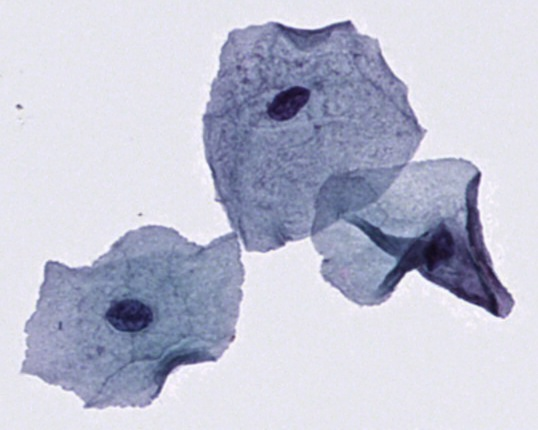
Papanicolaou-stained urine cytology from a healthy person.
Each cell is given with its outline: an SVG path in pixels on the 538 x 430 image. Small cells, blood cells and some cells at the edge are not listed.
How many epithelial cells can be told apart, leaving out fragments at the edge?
3 superficial squamous cells.
1. Superficial squamous cell: d="M351 21H339L319 29H292L271 21L231 31L219 55V70L213 79L211 97L203 117V149L215 185V198L244 247L251 251H274L288 241L308 237L317 229L331 226L344 215L371 203L389 187L397 170L412 160L425 137L424 129L410 109L407 89L384 61L379 44L367 35H360Z"
2. Superficial squamous cell: d="M322 185L314 204L312 246L323 257V278L343 297L364 308L379 306L395 292L400 280L411 271L439 286L458 302L481 313L503 317L502 319L511 316L516 308V300L503 287L484 246L477 198L482 171L476 163L468 160H430L381 165L346 175L339 174Z"
3. Superficial squamous cell: d="M239 237L229 233L207 245H199L169 227L146 225L125 234L104 256L88 267H67L59 261H47L37 307L25 324L27 353L21 371L74 392L85 407L90 409L145 407L152 404L171 372L181 366L217 360L234 340L245 278Z"